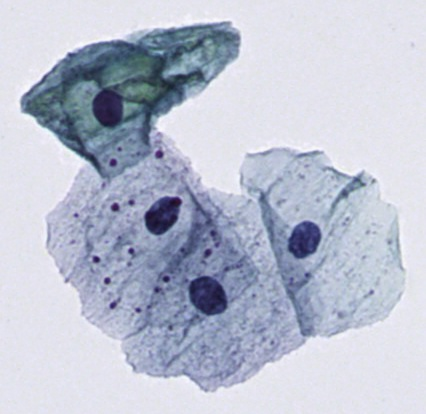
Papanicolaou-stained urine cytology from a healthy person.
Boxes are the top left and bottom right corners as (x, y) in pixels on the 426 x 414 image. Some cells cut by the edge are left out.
Superficial squamous epithelial cell at (19, 23), (241, 177)
Superficial squamous epithelial cell at (241, 147), (405, 337)
Superficial squamous epithelial cell at (47, 123), (251, 341)
Superficial squamous epithelial cell at (121, 187), (311, 393)
4 superficial squamous cells.